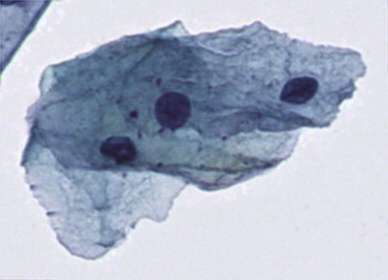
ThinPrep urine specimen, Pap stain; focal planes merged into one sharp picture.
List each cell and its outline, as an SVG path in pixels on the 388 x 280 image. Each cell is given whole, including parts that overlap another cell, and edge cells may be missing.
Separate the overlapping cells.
3 superficial squamous cells.
1. Superficial squamous epithelial cell: d="M361 54L303 42L275 30H268L260 21L240 29L229 28L162 38L155 43L125 81V117L132 126L148 135L157 136L193 129L216 141L238 138L254 131L268 133L305 128L324 131L334 125L341 104L352 99L355 86L366 75Z"
2. Superficial squamous epithelial cell: d="M29 112L32 139L49 148L66 170L126 174L155 172L187 180L202 192H221L242 185L289 161L294 156L300 139L302 118L300 98L293 87L292 76L288 73V50L271 45L238 55H220L205 49L185 47L169 36L142 33L115 40L78 63L38 100Z"
3. Superficial squamous epithelial cell: d="M183 20H177L153 32L122 37L65 59L45 70L41 80L33 134L27 142L22 163L27 169V180L35 200L45 206L46 215L59 242L78 259L94 261L106 256L126 239L142 218H149L154 223L167 221L174 201L192 184L191 163L205 141L199 113L201 107L212 98V74L208 59L182 23Z"